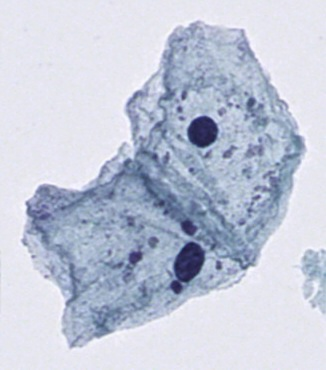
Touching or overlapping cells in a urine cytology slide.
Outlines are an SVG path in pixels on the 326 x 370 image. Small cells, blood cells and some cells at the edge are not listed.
1. Superficial squamous cell: d="M175 25L163 44L157 71L123 107L131 126L132 149L142 187L160 211L174 218L192 236L208 244L222 257L230 258L243 267H255L287 218L292 181L304 151L305 139L299 135L287 103L270 84L266 70L255 60L243 30L207 27L199 19L188 27Z"
2. Superficial squamous cell: d="M126 141L87 189L44 184L27 202L28 218L22 244L33 257L35 272L62 292V329L70 348H81L93 339L160 320L189 299L203 296L216 288L235 285L253 262L258 264L260 261L258 250L226 220L199 184L180 174L164 157L135 149Z"
Cells identified: 2 superficial squamous cells.